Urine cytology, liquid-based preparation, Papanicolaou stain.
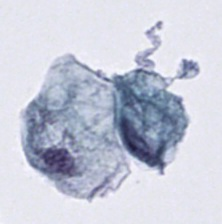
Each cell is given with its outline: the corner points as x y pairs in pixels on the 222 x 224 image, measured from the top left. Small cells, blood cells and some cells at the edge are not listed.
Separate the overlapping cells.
Cells identified: 2 superficial squamous cells.
1. Superficial squamous cell: [137 66 113 79 117 102 115 132 131 156 163 172 177 156 177 149 189 127 189 116 185 104 177 94 169 91 169 84 163 76 159 76 149 65]
2. Superficial squamous cell: [65 54 51 64 43 88 22 112 21 142 30 165 47 176 58 191 73 198 93 202 118 189 131 170 131 160 125 144 129 126 121 114 117 82 81 64 73 55]